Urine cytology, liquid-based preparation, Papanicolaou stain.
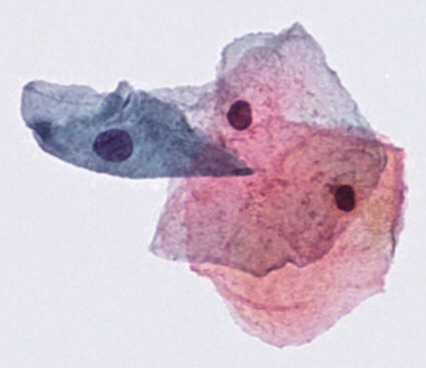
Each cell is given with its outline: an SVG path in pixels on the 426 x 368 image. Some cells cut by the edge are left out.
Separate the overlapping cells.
3 superficial squamous cells.
- d="M22 87L23 115L35 142L50 156L80 170L132 179L254 175L247 160L239 158L237 148L217 142L202 128L190 126L182 110L176 105L165 102L144 89L133 88L129 80H120L115 92H98L90 85H55L49 82L27 83Z": superficial squamous cell
- d="M303 24H292L275 34L260 31L241 34L223 51L217 75L213 80L193 83L183 88L155 86L140 95L133 127L144 131L157 142L170 174L166 202L149 247L154 255L175 263L196 262L219 266L253 278H264L272 271L283 268L286 263L297 270H303L318 262L334 248L340 234L366 206L388 166L385 148L378 144L368 119L327 67L322 50Z": superficial squamous cell
- d="M381 133L352 124L306 128L278 115L265 117L249 132L233 136L211 134L198 144L195 150V168L190 182L188 208L190 265L196 274L213 281L219 297L243 335L256 337L271 347L314 343L359 302L386 292L388 269L404 230L408 198L404 169L407 151Z": superficial squamous cell